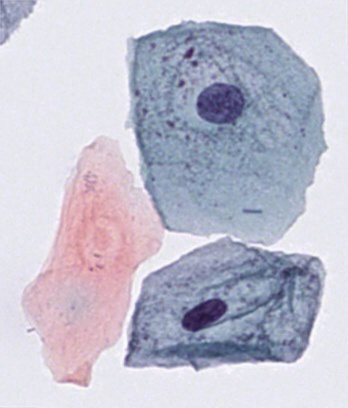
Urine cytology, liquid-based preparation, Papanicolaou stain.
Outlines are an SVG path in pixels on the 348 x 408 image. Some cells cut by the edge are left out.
1. Superficial squamous epithelial cell: d="M132 38L128 43V125L134 130L142 184L163 226L172 232L198 236L228 234L252 244H276L305 211L306 189L314 178L319 158L326 150V138L322 129V90L316 72L274 30L263 26L184 22L146 36Z"
2. Superficial squamous epithelial cell: d="M109 136L92 140L81 150L74 171L64 186L60 224L52 250L40 274L22 294V310L38 331L42 340L45 364L58 384L89 385L96 358L115 344L122 334L138 269L156 254L164 239V225L156 208L137 186L132 172L126 167L117 142Z"
3. Superficial squamous epithelial cell: d="M324 264L314 256L276 252L230 238L208 242L144 278L128 326V348L124 364L129 368L189 366L207 370L243 362H296L305 354L320 312L326 283Z"
3 superficial squamous cells.